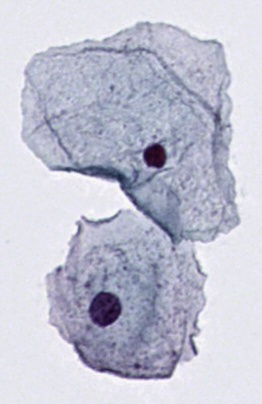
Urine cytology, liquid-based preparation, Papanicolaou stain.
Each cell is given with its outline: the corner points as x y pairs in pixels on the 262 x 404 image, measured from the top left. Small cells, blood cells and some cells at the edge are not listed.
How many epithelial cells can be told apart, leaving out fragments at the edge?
2 superficial squamous cells.
Superficial squamous epithelial cell at [30 59 25 70 25 87 21 92 21 135 23 142 49 170 70 170 93 178 119 182 131 203 176 240 211 242 239 224 239 212 235 204 235 180 227 166 232 136 229 121 232 102 227 93 231 78 220 43 195 38 171 24 141 22 105 40 83 40 51 48]
Superficial squamous epithelial cell at [81 219 69 242 66 263 45 278 49 298 49 321 74 346 82 362 97 372 129 380 171 378 177 364 193 360 197 355 197 316 205 305 206 274 197 260 197 250 193 241 183 230 181 220 175 212 165 212 154 218 127 209 111 218]